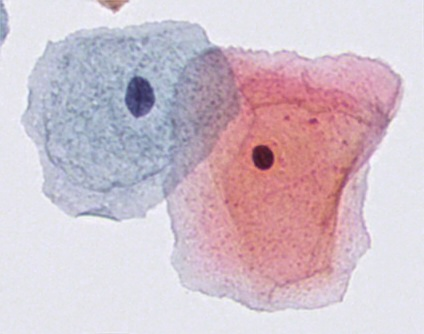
Urine cytology, liquid-based preparation, Papanicolaou stain.
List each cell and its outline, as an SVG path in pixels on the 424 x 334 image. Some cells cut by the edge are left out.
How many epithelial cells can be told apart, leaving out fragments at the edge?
2 superficial squamous cells.
1. Superficial squamous cell: d="M200 26L187 21H158L128 27H98L76 31L47 47L28 82V109L22 117V124L40 149V161L44 171L42 189L48 199L65 213L73 217L135 219L146 215L210 155L229 124L238 117L242 107V90L228 53L212 46L206 31Z"
2. Superficial squamous cell: d="M204 49L181 73L169 112L172 140L170 158L164 175V195L176 239L172 251V264L183 285L191 291L238 301L249 309L264 313L283 309H317L337 304L344 299L350 275L370 246V235L364 222L368 163L401 105L404 95L402 77L383 60L362 57L356 53L306 59L291 51L270 53L248 51L238 47Z"